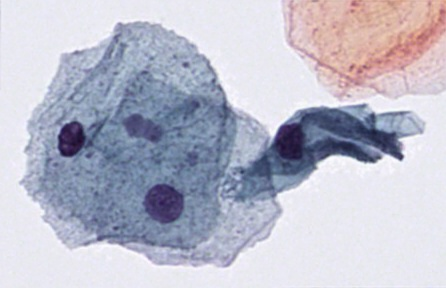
ThinPrep urine specimen, Pap stain; focal planes merged into one sharp picture.
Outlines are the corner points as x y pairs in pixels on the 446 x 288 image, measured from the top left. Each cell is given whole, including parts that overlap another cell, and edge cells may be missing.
1. Superficial squamous cell: [426 124 415 112 397 110 379 114 367 104 355 104 345 108 302 108 288 117 280 127 269 150 254 169 249 179 249 187 255 194 278 194 295 189 315 172 321 161 337 154 361 162 376 162 383 156 402 157 401 140 407 136 423 133]
2. Superficial squamous cell: [120 21 110 27 100 41 60 53 41 98 32 110 24 133 29 162 21 188 48 224 54 239 62 246 74 248 114 242 156 245 172 249 194 248 210 238 222 221 220 192 236 144 236 121 229 96 216 78 206 53 191 40 146 21]
3. Superficial squamous cell: [134 72 122 84 108 123 72 154 50 161 44 166 43 183 50 209 76 228 99 236 152 264 188 268 233 266 264 243 281 219 273 188 270 142 266 131 260 123 251 118 225 112 172 85 153 79 144 72]
In this view: 3 superficial squamous cells.